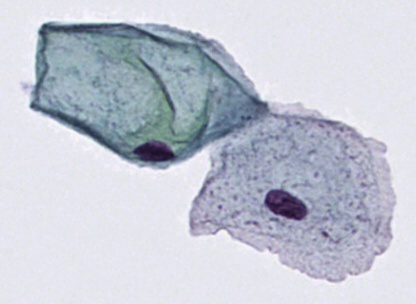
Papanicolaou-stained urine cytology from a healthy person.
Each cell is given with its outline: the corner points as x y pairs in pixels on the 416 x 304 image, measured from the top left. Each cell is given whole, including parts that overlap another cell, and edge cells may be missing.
Superficial squamous cell at [38 32 36 86 30 94 32 108 79 134 92 138 130 164 168 168 203 151 212 142 239 132 266 112 266 104 222 44 192 31 180 30 167 24 48 22]
Superficial squamous cell at [211 146 208 152 210 169 190 206 188 216 190 232 195 236 228 232 238 242 262 251 274 252 285 266 300 270 312 278 336 284 350 276 359 276 369 271 374 258 392 243 392 215 396 206 396 195 390 167 386 161 386 148 380 141 362 138 349 125 332 121 302 104 262 102 246 124 222 136]
In this view: 2 superficial squamous cells.